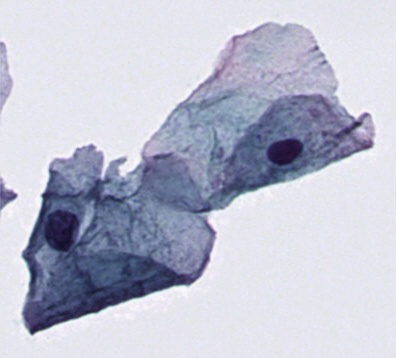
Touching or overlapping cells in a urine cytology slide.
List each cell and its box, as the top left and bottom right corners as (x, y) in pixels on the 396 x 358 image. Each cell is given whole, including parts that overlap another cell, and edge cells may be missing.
Superficial squamous cells: (138, 23), (373, 215); (22, 147), (216, 333)
In this view: 2 superficial squamous cells.